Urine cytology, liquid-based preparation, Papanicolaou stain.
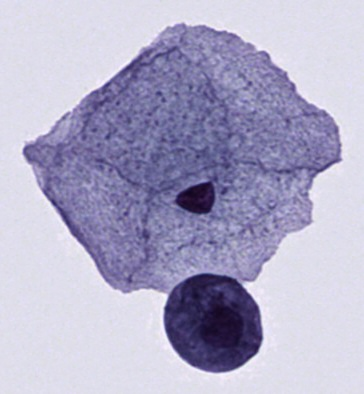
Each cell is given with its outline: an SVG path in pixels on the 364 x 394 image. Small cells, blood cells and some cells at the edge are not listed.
1. Superficial squamous cell: d="M233 33L214 30L206 25L168 27L149 46L144 47L129 66L124 67L104 87L90 93L75 110L61 118L50 133L36 138L24 147V158L32 165L36 181L72 235L93 258L104 279L115 289L172 291L184 282L202 275L250 283L260 275L263 264L272 257L284 237L312 221V179L318 171L336 164L342 155L336 121L326 111L303 100L289 76L266 51L256 49Z"
2. Superficial squamous cell: d="M194 275L176 286L167 300L164 309V328L168 341L176 353L193 367L211 373H229L243 366L260 349L264 339L260 311L256 301L236 280L226 275Z"
Cells identified: 2 superficial squamous cells.